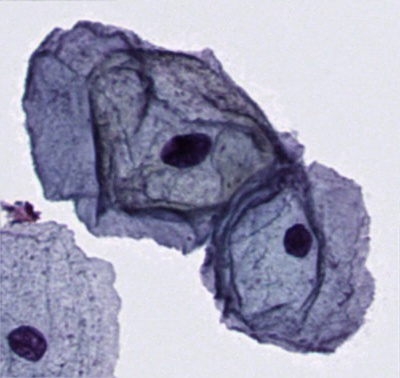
ThinPrep urine specimen, Pap stain; focal planes merged into one sharp picture.
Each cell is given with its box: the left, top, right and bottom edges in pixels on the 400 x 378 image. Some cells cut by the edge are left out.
1. Superficial squamous epithelial cell: left=22, top=21, right=304, bottom=253
2. Superficial squamous epithelial cell: left=200, top=161, right=376, bottom=353
2 superficial squamous cells.